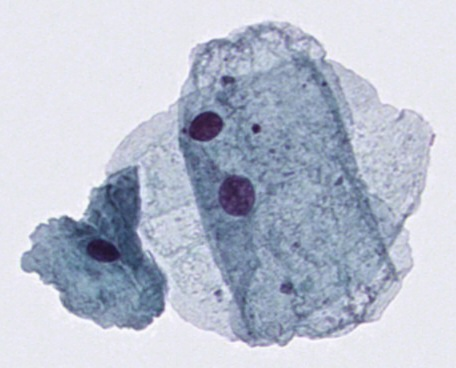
Papanicolaou-stained urine cytology from a healthy person.
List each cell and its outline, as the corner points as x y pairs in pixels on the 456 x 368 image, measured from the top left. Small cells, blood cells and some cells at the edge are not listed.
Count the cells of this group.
2 superficial squamous cells.
1. Superficial squamous cell: [272 20 238 28 224 38 202 42 193 47 190 54 190 72 179 101 170 110 160 112 136 128 116 149 106 170 110 178 132 174 138 181 140 212 136 226 145 246 168 274 170 304 174 310 202 330 217 332 255 348 286 346 295 336 316 340 344 336 360 324 375 322 382 316 412 266 412 254 404 231 404 222 420 206 430 163 430 148 434 143 434 132 424 118 412 110 400 109 380 101 371 83 348 68 327 60 324 57 321 43 288 22]
2. Superficial squamous cell: [130 168 108 176 104 183 92 190 87 213 82 220 60 216 37 226 31 234 32 247 21 259 20 267 24 272 38 274 44 283 55 288 62 306 72 314 90 318 104 328 144 330 166 307 168 278 156 260 144 251 137 236 136 228 140 219 140 183 137 173]